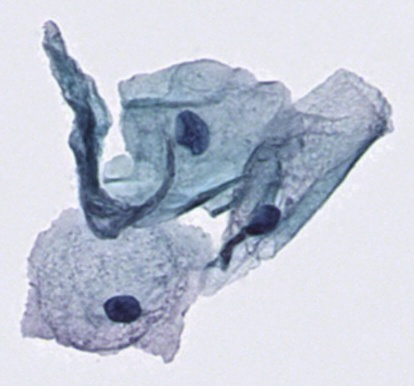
Papanicolaou-stained urine cytology from a healthy person.
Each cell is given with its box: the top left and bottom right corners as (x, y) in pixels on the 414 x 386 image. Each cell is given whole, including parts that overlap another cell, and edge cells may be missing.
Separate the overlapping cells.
In this view: 4 superficial squamous cells.
Superficial squamous cells: (41, 20), (114, 205); (81, 59), (305, 229); (213, 69), (393, 285); (21, 209), (215, 363)